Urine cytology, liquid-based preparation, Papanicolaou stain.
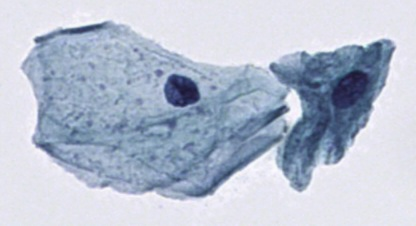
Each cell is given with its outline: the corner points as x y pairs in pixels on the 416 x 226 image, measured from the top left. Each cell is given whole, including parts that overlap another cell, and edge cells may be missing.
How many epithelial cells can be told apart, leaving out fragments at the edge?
Cells identified: 2 superficial squamous cells.
- [392 40 379 39 363 47 348 45 328 53 298 51 276 59 271 65 270 73 286 87 295 90 304 109 303 117 283 145 280 167 295 190 305 189 316 165 334 165 341 160 369 121 374 101 387 81 390 61 396 48]: superficial squamous cell
- [22 63 22 69 34 87 38 101 38 124 32 143 88 187 110 187 126 195 142 195 154 191 163 197 182 201 206 197 238 169 246 167 250 161 278 144 290 131 286 100 288 89 268 70 257 65 220 67 196 63 140 37 119 23 104 22 50 31 37 40]: superficial squamous cell